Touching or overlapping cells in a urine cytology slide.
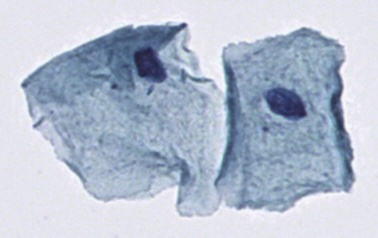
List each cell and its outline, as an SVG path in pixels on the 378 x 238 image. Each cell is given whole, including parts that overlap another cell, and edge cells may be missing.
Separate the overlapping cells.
Cells identified: 2 superficial squamous cells.
- d="M341 44L309 27H303L287 35L233 43L224 49L227 145L215 183L227 206L232 209H264L282 213L290 210L301 198L308 195L345 193L353 189V146L345 128L341 104V66L345 61V50Z": superficial squamous epithelial cell
- d="M23 81L32 126L51 143L55 155L81 179L97 200L137 201L150 199L161 191L175 189L177 191V213L182 217H209L220 207L217 177L225 147V99L216 80L201 73L199 60L191 49L186 23H161L117 29L73 51L57 55Z": superficial squamous epithelial cell